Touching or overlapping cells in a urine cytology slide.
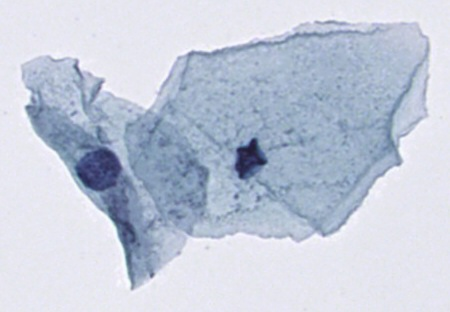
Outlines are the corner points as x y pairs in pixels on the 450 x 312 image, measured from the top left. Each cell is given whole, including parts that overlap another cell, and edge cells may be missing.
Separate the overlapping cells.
In this view: 2 superficial squamous cells.
Superficial squamous epithelial cell at [426 35 413 22 350 24 337 20 305 22 284 34 254 40 241 46 230 46 211 52 197 50 184 54 173 64 171 74 161 87 152 108 139 112 125 127 125 148 130 168 147 190 161 218 187 236 221 238 245 233 263 238 289 238 301 242 313 234 333 235 359 208 373 182 389 168 395 168 401 163 402 157 397 148 398 139 411 132 427 114 431 45]
Superficial squamous epithelial cell at [29 60 21 70 21 77 33 94 25 110 31 126 39 138 64 159 82 193 115 222 123 244 131 286 141 288 183 250 187 237 193 234 205 216 209 175 178 129 153 110 143 110 135 103 107 91 103 86 103 79 85 72 75 58 41 56]